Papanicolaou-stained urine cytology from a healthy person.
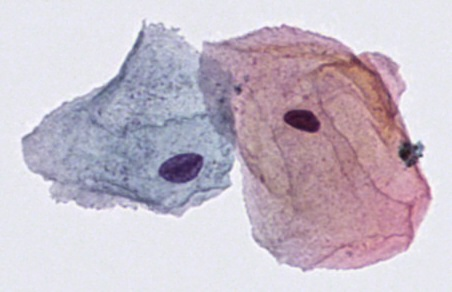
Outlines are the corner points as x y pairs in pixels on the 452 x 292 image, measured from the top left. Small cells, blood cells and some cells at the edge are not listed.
1. Superficial squamous cell: [224 62 206 46 202 52 186 42 178 30 158 22 147 24 139 32 114 80 85 96 58 106 46 114 39 125 22 139 22 156 26 165 49 180 50 194 56 202 72 202 97 210 114 206 146 206 159 214 182 216 186 210 212 200 230 184 230 172 238 146 234 110 236 85]
2. Superficial squamous cell: [204 44 198 59 199 89 211 124 238 152 242 168 242 195 252 224 254 241 282 264 300 270 361 270 392 259 407 250 429 210 432 190 420 168 424 146 408 138 398 101 378 72 362 62 342 42 293 26 259 28 236 38]
Cells identified: 2 superficial squamous cells.